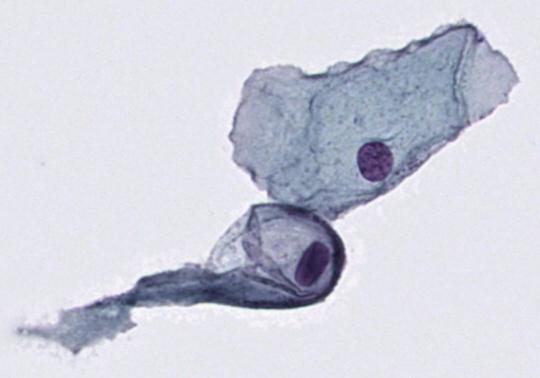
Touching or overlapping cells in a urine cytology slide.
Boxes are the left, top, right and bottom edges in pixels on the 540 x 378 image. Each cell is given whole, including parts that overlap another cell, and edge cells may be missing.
- left=228, top=21, right=518, bottom=221: superficial squamous epithelial cell
- left=206, top=201, right=346, bottom=307: superficial squamous epithelial cell
2 superficial squamous cells.